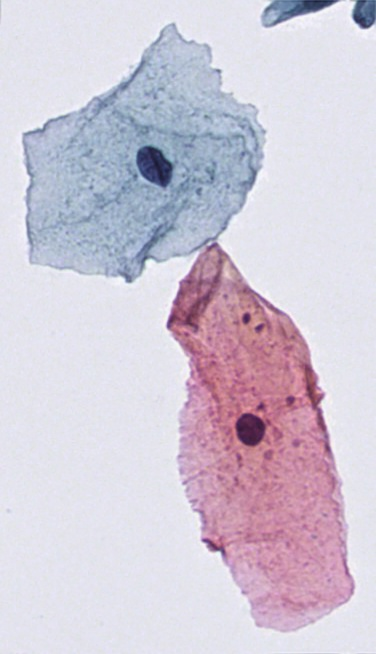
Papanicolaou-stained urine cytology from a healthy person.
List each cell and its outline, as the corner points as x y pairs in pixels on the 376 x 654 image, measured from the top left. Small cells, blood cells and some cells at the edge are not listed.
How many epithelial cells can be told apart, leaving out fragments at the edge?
In this view: 2 superficial squamous cells.
- [209 46 185 40 172 23 166 26 158 39 148 47 136 71 120 85 97 96 84 109 47 121 39 129 29 131 22 137 24 163 30 175 30 185 26 191 26 233 31 263 70 269 82 275 108 275 134 281 141 276 146 262 186 257 218 239 231 218 245 204 264 160 266 135 258 124 255 107 250 103 236 101 232 95 223 92 222 75 212 65 212 49]: superficial squamous epithelial cell
- [212 243 198 253 193 267 181 281 167 322 169 332 180 343 190 361 186 400 178 415 180 442 176 465 188 503 198 513 202 523 202 541 208 549 220 554 249 601 254 623 265 629 292 633 344 605 356 589 348 567 348 524 344 515 342 481 336 469 326 421 320 409 324 391 310 361 308 343 294 321 255 292 238 273 232 259 221 246]: superficial squamous epithelial cell